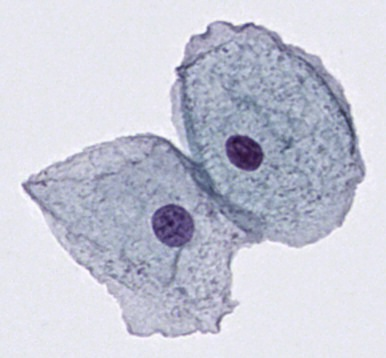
ThinPrep urine specimen, Pap stain; focal planes merged into one sharp picture.
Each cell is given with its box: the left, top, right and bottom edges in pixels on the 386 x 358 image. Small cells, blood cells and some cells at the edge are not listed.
Superficial squamous epithelial cell at left=171, top=21, right=365, bottom=247
Superficial squamous epithelial cell at left=23, top=133, right=265, bottom=337
Cells identified: 2 superficial squamous cells.